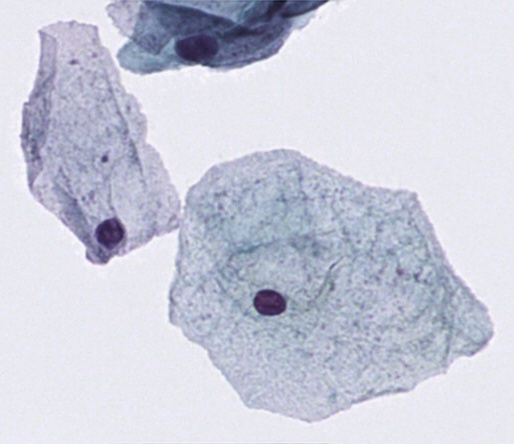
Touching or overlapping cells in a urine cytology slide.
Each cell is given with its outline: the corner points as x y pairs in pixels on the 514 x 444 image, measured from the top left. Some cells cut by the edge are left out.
- [56 22 39 30 39 68 33 91 21 113 21 150 27 166 27 184 33 198 53 212 82 240 87 249 87 260 96 266 103 266 121 254 145 246 157 236 175 232 181 224 181 201 160 156 148 143 147 122 134 96 123 87 120 72 109 50 102 45 97 26 82 22]: superficial squamous cell
- [185 194 175 272 169 288 169 320 180 327 191 342 205 348 211 361 231 382 246 407 253 410 269 410 304 422 319 422 363 400 411 391 424 379 443 374 454 359 481 352 493 336 493 324 488 311 452 270 430 220 413 191 369 186 333 168 317 164 299 152 280 148 251 153 211 166]: superficial squamous cell
Cells identified: 2 superficial squamous cells.